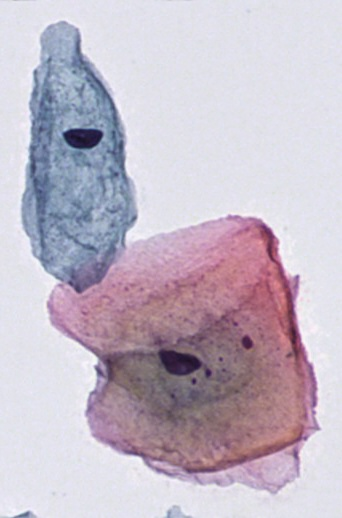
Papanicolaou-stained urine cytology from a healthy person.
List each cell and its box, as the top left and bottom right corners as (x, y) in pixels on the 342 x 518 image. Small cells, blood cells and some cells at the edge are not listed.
Superficial squamous cells: (21, 23), (137, 291); (47, 215), (319, 493)
In this view: 2 superficial squamous cells.